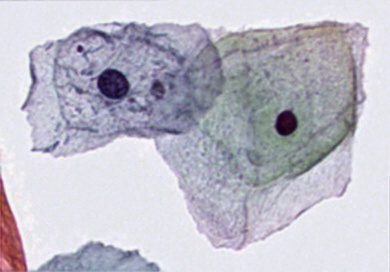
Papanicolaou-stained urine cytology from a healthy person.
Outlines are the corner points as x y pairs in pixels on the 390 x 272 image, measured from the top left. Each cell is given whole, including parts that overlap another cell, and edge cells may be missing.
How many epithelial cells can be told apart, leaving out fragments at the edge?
2 superficial squamous cells.
Superficial squamous cell at [219 50 211 44 208 33 201 24 181 26 171 22 151 26 135 22 95 24 81 27 62 40 39 44 29 53 31 87 23 104 23 114 31 125 33 149 55 156 74 156 101 148 123 136 149 138 190 129 209 110 223 89 225 77]
Superficial squamous cell at [363 24 325 20 285 28 221 32 167 82 151 110 155 144 159 154 174 170 198 230 206 235 214 247 241 250 283 230 323 199 344 195 351 180 353 138 361 107 365 102 363 64 368 36]